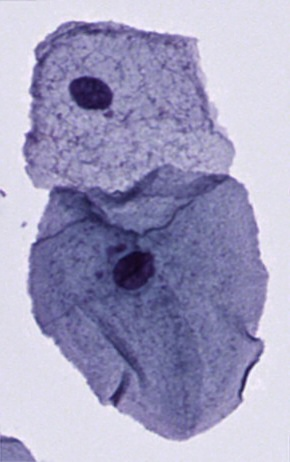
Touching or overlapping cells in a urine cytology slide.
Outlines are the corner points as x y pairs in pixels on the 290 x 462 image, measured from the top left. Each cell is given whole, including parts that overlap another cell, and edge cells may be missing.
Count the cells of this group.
2 superficial squamous cells.
Superficial squamous cell at [64 21 42 38 36 48 36 66 30 81 33 98 30 117 33 130 25 135 25 144 21 150 25 171 32 182 47 188 66 190 70 202 129 233 162 231 179 213 220 191 234 161 233 135 221 123 210 99 208 78 201 67 199 39 184 35 157 35 152 31 140 31 106 20 94 24]
Superficial squamous cell at [53 187 39 223 37 241 29 251 27 292 31 297 31 313 39 329 80 370 103 405 109 405 133 417 148 430 165 439 185 441 197 433 205 432 233 413 243 399 245 379 265 350 265 344 257 331 269 285 269 274 259 254 259 228 245 187 228 175 189 173 169 165 155 169 121 193 105 193 95 189 85 191 70 185]